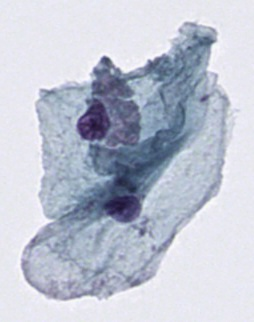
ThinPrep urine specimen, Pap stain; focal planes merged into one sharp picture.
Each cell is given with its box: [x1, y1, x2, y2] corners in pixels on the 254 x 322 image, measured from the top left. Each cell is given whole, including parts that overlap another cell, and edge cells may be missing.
- [35, 23, 217, 223]: superficial squamous epithelial cell
- [21, 76, 231, 301]: superficial squamous epithelial cell
2 superficial squamous cells.